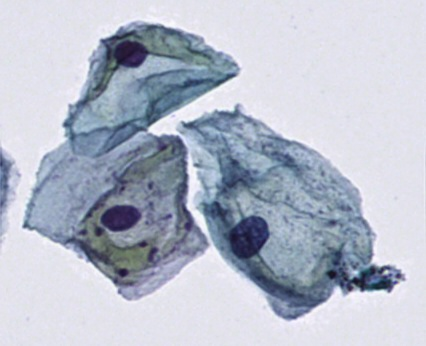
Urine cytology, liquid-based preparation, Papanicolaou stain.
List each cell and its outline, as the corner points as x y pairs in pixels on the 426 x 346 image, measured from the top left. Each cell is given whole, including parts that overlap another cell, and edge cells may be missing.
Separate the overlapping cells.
In this view: 3 superficial squamous cells.
- [236 61 213 50 193 33 145 21 127 23 111 37 100 40 91 53 89 73 81 99 71 107 63 124 68 143 76 152 92 159 114 152 143 134 147 127 237 76 239 67]: superficial squamous epithelial cell
- [123 123 79 133 42 158 23 225 28 230 91 261 114 282 122 297 134 301 157 290 173 279 188 263 203 255 209 247 209 239 187 207 189 173 185 143 176 135 157 135 147 132 135 123]: superficial squamous epithelial cell
- [183 124 181 132 190 145 197 180 195 204 207 221 214 246 231 267 261 287 271 309 285 319 303 316 330 298 338 285 347 287 351 275 369 265 373 259 375 234 361 214 359 191 329 161 299 142 284 139 240 109 211 111]: superficial squamous epithelial cell